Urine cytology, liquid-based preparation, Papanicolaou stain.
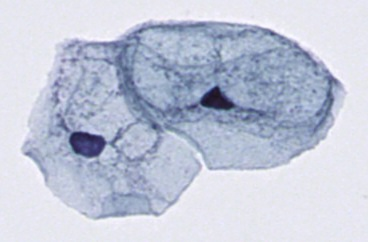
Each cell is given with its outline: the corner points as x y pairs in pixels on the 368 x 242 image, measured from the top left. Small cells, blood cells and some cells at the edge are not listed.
Superficial squamous epithelial cell at [116 41 118 79 122 94 132 112 154 127 169 130 185 138 202 155 208 169 271 169 288 162 322 141 346 99 344 85 319 58 286 36 270 29 223 21 145 21 128 29]
Superficial squamous epithelial cell at [58 44 46 86 28 119 30 133 22 145 23 153 40 167 51 191 64 203 88 218 107 219 128 215 162 214 177 202 201 171 202 163 196 148 182 133 171 127 164 111 155 106 138 87 131 51 125 40 67 39]
Cells identified: 2 superficial squamous cells.